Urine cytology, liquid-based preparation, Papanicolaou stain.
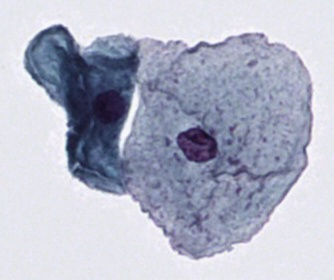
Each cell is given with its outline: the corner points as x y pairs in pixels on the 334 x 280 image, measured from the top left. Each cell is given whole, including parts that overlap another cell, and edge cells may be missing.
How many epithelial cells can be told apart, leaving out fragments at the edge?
2 superficial squamous cells.
1. Superficial squamous epithelial cell: [49 27 29 43 25 50 25 66 32 77 67 113 67 167 76 179 93 190 109 194 126 194 127 164 119 148 119 141 133 102 139 67 137 42 130 36 115 34 103 36 82 50 67 29 62 26]
2. Superficial squamous epithelial cell: [259 32 231 36 218 44 201 42 196 46 185 46 177 40 158 42 152 39 139 43 139 106 131 122 130 134 123 144 123 186 144 213 163 230 170 247 182 256 208 258 227 252 231 246 252 239 265 226 276 205 307 168 307 146 313 124 312 80 305 64 292 49 284 44 269 41]